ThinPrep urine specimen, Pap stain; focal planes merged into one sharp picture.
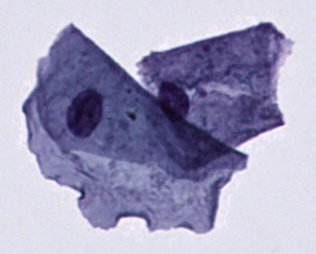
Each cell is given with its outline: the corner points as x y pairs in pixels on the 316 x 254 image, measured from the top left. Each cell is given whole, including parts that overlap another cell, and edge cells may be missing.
1. Superficial squamous cell: [293 42 271 23 260 23 247 29 208 37 192 45 146 55 136 69 140 84 148 97 144 113 144 134 124 149 124 155 148 161 174 173 192 173 220 161 228 149 238 147 256 134 282 127 284 117 276 102 278 73 291 53]
2. Superficial squamous cell: [66 25 47 55 37 63 36 87 22 104 28 121 26 145 38 157 42 175 78 192 80 195 79 211 95 227 114 229 120 220 138 217 152 231 168 227 185 227 198 233 210 233 216 224 220 191 235 173 247 167 247 157 220 144 193 125 171 120 154 97 142 89 115 60 91 42 76 25]
Cells identified: 2 superficial squamous cells.